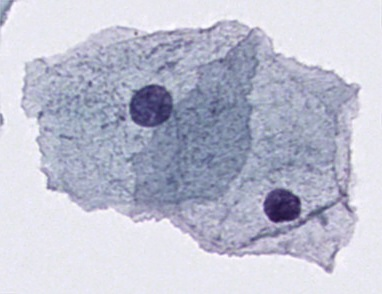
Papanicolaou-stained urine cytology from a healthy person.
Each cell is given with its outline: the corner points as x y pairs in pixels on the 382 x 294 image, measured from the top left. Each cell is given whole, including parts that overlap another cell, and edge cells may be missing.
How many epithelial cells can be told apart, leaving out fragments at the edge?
Cells identified: 2 superficial squamous cells.
1. Superficial squamous cell: [268 37 261 29 250 29 231 19 207 29 181 27 154 33 141 33 130 27 108 27 65 53 53 57 40 57 29 62 25 68 21 105 39 126 37 145 41 150 41 167 49 189 67 194 86 211 115 209 134 221 166 219 192 203 217 198 236 177 250 153 253 136 249 92 257 70 272 52]
2. Superficial squamous cell: [255 29 228 56 201 70 192 93 182 100 173 115 160 127 148 149 138 157 137 204 153 217 167 218 177 229 190 234 207 252 233 257 288 255 311 261 326 271 333 271 338 251 348 244 357 225 358 214 351 200 355 187 355 175 351 166 351 124 359 113 359 87 329 69 305 65 287 55 276 53 267 35]